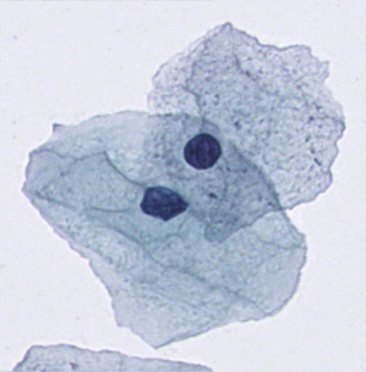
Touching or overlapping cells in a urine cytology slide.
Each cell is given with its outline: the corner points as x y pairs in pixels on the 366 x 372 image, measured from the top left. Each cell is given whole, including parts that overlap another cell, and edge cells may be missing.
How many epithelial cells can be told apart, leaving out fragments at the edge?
Cells identified: 2 superficial squamous cells.
1. Superficial squamous cell: [228 23 217 26 199 38 191 48 173 56 159 68 147 100 149 114 143 161 128 172 142 186 148 211 162 220 181 222 211 242 223 242 233 232 245 228 259 217 309 202 327 190 333 181 331 166 337 158 337 142 345 128 339 102 325 86 329 75 325 61 315 58 307 46 262 44]
2. Superficial squamous cell: [32 151 27 162 23 185 25 196 54 231 67 240 75 252 88 260 91 269 103 281 111 295 118 324 135 332 153 349 160 350 168 344 205 333 223 324 269 318 279 314 297 292 299 274 307 258 306 239 284 213 275 185 264 170 245 153 225 142 203 119 186 112 157 114 126 110 116 114 104 114 77 126 58 124 53 128 50 140]